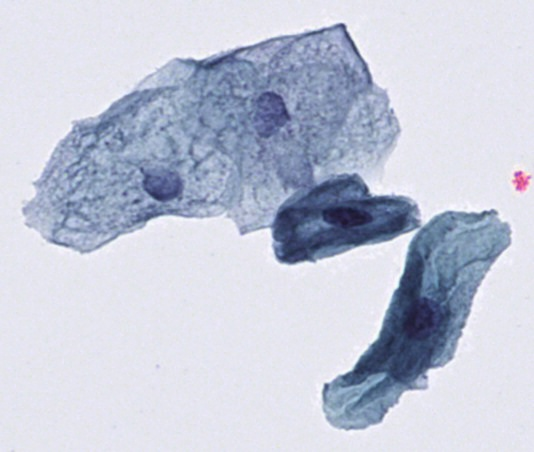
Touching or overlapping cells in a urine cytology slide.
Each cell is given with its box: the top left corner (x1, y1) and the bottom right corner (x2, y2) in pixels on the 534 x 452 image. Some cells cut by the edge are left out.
Superficial squamous cell at x1=187, y1=24, x2=401, y2=234
Superficial squamous cell at x1=23, y1=52, x2=258, y2=254
Superficial squamous cell at x1=271, y1=176, x2=423, y2=264
Superficial squamous cell at x1=325, y1=210, x2=512, y2=432
In this view: 4 superficial squamous cells.